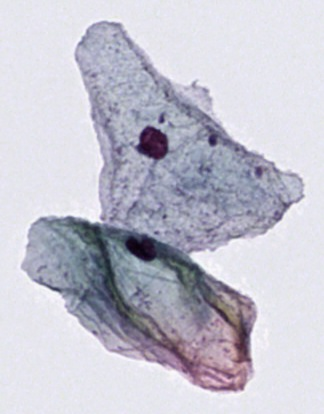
ThinPrep urine specimen, Pap stain; focal planes merged into one sharp picture.
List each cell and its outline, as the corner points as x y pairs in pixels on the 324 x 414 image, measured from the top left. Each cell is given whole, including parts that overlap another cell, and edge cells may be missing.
1. Superficial squamous cell: [91 25 78 43 74 56 88 91 90 115 104 161 100 171 100 213 106 225 116 231 148 239 162 250 185 255 222 247 233 239 258 237 276 225 288 207 302 198 304 183 297 174 279 170 272 161 231 140 212 115 212 99 202 85 176 85 159 74 125 28 116 21 99 21]
2. Superficial squamous cell: [32 223 22 261 23 270 42 287 63 296 70 315 96 335 107 350 180 371 196 386 213 393 240 393 250 383 254 373 250 339 258 315 251 298 214 278 174 247 142 233 115 229 70 215 41 217]
2 superficial squamous cells.